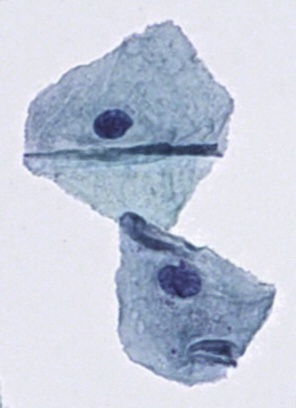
Touching or overlapping cells in a urine cytology slide.
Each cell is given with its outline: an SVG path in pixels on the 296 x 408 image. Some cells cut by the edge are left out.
Superficial squamous cell at d="M168 20L128 36L103 58L72 69L62 76L61 81L44 88L29 106L24 127L26 152L22 160L25 168L33 175L54 180L64 191L103 216L120 220L121 224L139 222L160 230H168L175 225L179 212L197 184L210 172L214 160L225 154L228 147V123L234 110L232 96L214 80L183 31Z"
Superficial squamous cell at d="M126 213L120 218V264L114 277L120 306L118 336L126 355L154 374L187 386L223 381L269 318L276 297V286L257 279L246 269L238 268L210 248H198L178 234L164 232L147 223L134 212Z"
In this view: 2 superficial squamous cells.